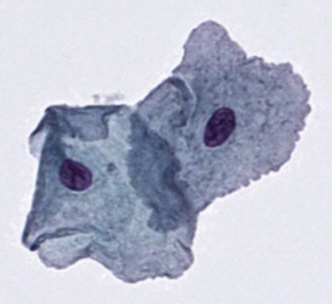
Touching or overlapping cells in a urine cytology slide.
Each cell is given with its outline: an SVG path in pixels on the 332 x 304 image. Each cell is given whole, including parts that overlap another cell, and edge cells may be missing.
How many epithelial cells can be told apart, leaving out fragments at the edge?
In this view: 2 superficial squamous cells.
1. Superficial squamous epithelial cell: d="M213 20L202 23L188 36L184 46V58L170 78L154 88L140 102L132 117V148L128 158L130 178L134 188L157 219L167 224L193 218L212 200L246 187L284 166L294 152L310 110V92L306 82L299 77L291 63L266 62L246 56V52L229 37L223 26Z"
2. Superficial squamous epithelial cell: d="M48 108L30 138L38 146L36 155L40 166L34 203L22 232L23 245L34 251L50 268H68L82 258H92L125 282H141L150 278H178L185 273L194 261L192 242L196 232V210L184 188L176 155L167 141L155 133L134 108L125 104L83 108L57 104Z"